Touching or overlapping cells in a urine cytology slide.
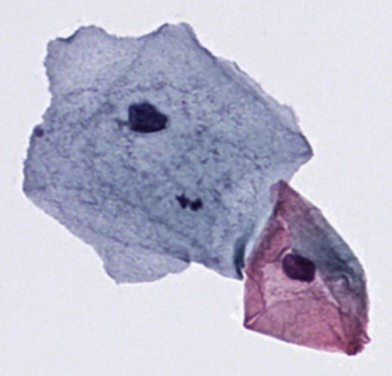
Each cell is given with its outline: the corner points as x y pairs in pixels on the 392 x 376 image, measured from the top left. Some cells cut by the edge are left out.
- [50 41 46 47 44 66 52 100 30 136 22 183 27 197 40 210 94 248 102 258 109 276 122 284 156 280 184 271 192 262 212 268 226 278 244 278 251 250 270 224 277 188 312 158 312 147 299 128 294 110 275 101 232 61 216 58 199 43 190 24 164 24 152 33 138 38 114 36 96 26 84 26 67 38]: superficial squamous cell
- [276 182 270 189 270 216 257 236 244 270 244 327 256 334 270 336 288 344 356 356 370 344 370 298 364 268 342 236 313 203 298 194 288 183]: superficial squamous cell
2 superficial squamous cells.